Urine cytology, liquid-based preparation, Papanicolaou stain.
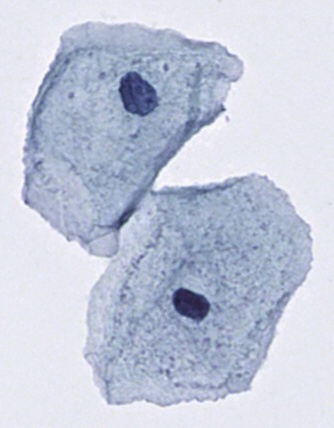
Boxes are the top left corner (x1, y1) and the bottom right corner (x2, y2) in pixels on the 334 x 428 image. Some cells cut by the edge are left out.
- x1=21, y1=22, x2=243, y2=258: superficial squamous cell
- x1=83, y1=174, x2=313, y2=406: superficial squamous cell
2 superficial squamous cells.